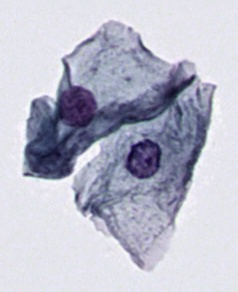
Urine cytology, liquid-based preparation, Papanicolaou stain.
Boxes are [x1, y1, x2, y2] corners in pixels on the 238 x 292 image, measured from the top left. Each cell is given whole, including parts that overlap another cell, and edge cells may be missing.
Superficial squamous cells: [23, 22, 195, 180]; [73, 62, 215, 272]
2 superficial squamous cells.